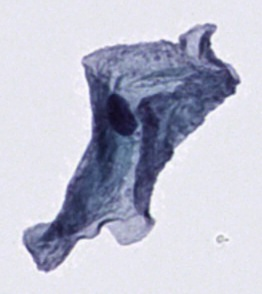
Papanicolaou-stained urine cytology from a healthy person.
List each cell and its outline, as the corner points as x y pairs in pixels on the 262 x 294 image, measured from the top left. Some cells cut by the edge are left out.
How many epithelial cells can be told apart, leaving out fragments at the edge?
In this view: 2 superficial squamous cells.
Superficial squamous cell at [212 23 187 29 176 43 147 41 131 45 111 45 83 57 81 66 89 84 93 110 93 135 67 187 61 213 49 225 53 237 75 241 94 235 103 223 119 243 132 245 150 232 155 221 149 211 149 203 159 173 178 144 203 123 209 112 232 94 239 83 239 77 232 66 218 60 211 51 211 39 215 32]
Superficial squamous cell at [72 189 65 191 57 211 50 219 33 225 21 234 24 248 38 269 45 274 54 275 53 269 80 244 93 224 89 204 81 194]